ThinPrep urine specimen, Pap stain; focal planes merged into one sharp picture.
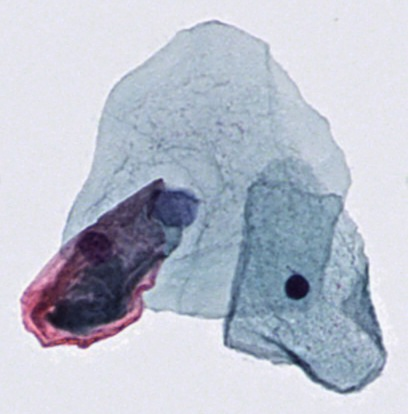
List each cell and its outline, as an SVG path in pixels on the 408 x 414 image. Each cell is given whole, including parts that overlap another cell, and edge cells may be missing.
1. Superficial squamous cell: d="M204 21L196 27L176 33L165 48L138 69L129 72L110 91L98 124L92 169L70 211L68 232L74 245L91 264L125 277L143 294L150 310L173 311L204 319H227L241 313H260L287 305L294 300L303 284L317 278L328 261L332 229L344 211V199L352 185V178L343 154L332 139L330 125L302 99L298 87L277 63L265 42L220 21Z"
2. Superficial squamous cell: d="M177 228L157 216L138 199H131L110 210L96 224L66 242L22 294L24 327L45 347H86L102 335L114 331L142 308L140 291L155 279L162 257L178 233Z"
3. Superficial squamous cell: d="M278 163L253 184L246 199L244 231L236 271L232 278L230 311L222 331L223 342L232 351L246 353L274 365H295L326 390L341 395H352L362 391L379 376L388 357L370 295V263L364 239L352 217L345 212L344 199L317 188L308 172L296 163Z"
Cells identified: 3 superficial squamous cells.